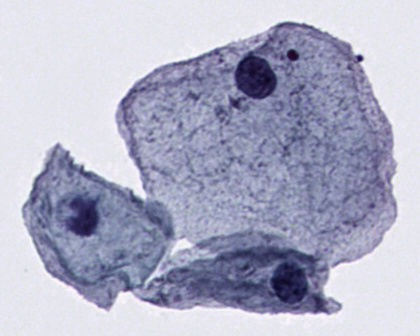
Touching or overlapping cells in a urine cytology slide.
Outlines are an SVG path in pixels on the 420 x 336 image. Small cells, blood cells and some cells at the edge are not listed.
- d="M132 86L116 110V127L125 140L131 160L141 174L147 199L162 216L165 226L174 238L181 237L192 244L218 251L265 250L274 254L294 252L321 266H337L342 262L354 261L372 251L380 244L383 234L396 220L398 209L390 186V180L396 172V160L392 156V128L374 96L361 61L348 42L306 24L282 22L272 26L266 33L232 42L202 56L164 64Z": superficial squamous epithelial cell
- d="M55 144L46 153L42 170L34 181L29 198L22 206L23 221L50 274L72 286L88 301L110 310L117 295L136 288L145 281L166 256L176 240L172 218L161 203L145 200L127 187L108 182L82 168L63 145Z": superficial squamous epithelial cell
- d="M134 288V294L141 301L173 310H189L199 306L238 308L256 314H334L340 310V304L328 297L324 291L328 280V269L324 264L306 253L288 248L285 243L262 234L215 238L174 251L164 258L153 277L148 278V273L140 276Z": superficial squamous epithelial cell
3 superficial squamous cells.